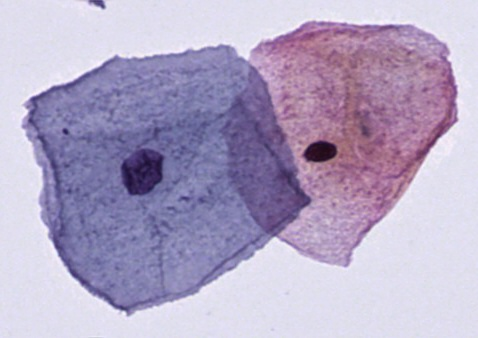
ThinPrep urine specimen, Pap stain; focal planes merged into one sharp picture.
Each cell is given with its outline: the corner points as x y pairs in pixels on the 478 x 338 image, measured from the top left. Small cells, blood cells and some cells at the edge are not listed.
1. Superficial squamous cell: [413 25 352 25 311 21 285 35 261 41 248 56 247 73 221 125 231 162 231 177 239 195 258 224 269 235 275 235 313 261 349 267 359 241 396 206 422 167 431 147 455 124 459 116 457 81 449 61 448 47 431 33 421 31]
2. Superficial squamous cell: [231 45 215 45 173 55 113 56 101 67 79 79 51 87 40 95 31 97 25 105 22 128 33 145 34 157 43 170 43 187 39 203 42 221 49 231 49 237 71 275 88 292 123 313 136 313 141 309 195 294 221 273 233 269 257 253 270 237 279 235 303 209 305 191 299 183 294 155 279 127 265 81 250 62 245 61]
In this view: 2 superficial squamous cells.